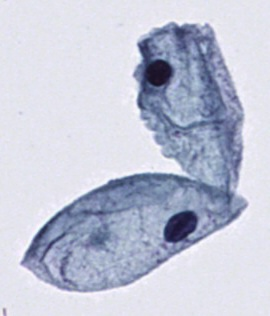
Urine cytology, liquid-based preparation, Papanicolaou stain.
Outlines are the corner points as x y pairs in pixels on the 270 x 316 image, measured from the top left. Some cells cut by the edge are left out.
- [167 22 159 28 151 29 137 42 141 61 133 76 139 88 137 104 141 119 159 144 164 157 175 160 191 178 218 193 232 194 239 181 243 155 243 107 212 27 207 24 177 25]: superficial squamous epithelial cell
- [248 202 243 196 178 174 151 172 117 178 77 198 52 217 38 231 21 264 39 280 71 292 100 292 121 288 139 280 174 254 201 242 243 214]: superficial squamous epithelial cell
In this view: 2 superficial squamous cells.